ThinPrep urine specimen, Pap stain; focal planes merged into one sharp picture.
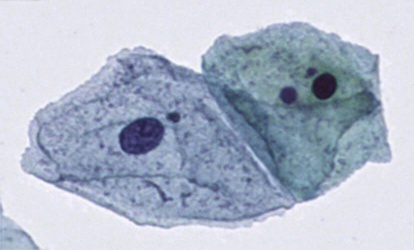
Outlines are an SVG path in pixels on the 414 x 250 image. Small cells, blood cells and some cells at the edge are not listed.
1. Superficial squamous cell: d="M222 35L210 46L201 60L207 88L230 125L294 200L312 201L335 189L365 164L391 161L381 101L378 56L361 45L347 43L333 33L319 31L301 21L275 23L245 35Z"
2. Superficial squamous cell: d="M21 159V169L24 173L111 210L133 224L153 228L192 225L243 227L270 214L282 215L297 200L282 173V142L269 130L265 110L254 98L243 91L231 89L217 78L191 71L141 45L109 55L99 73L70 93L41 108L31 122L30 146L25 148Z"
Cells identified: 2 superficial squamous cells.